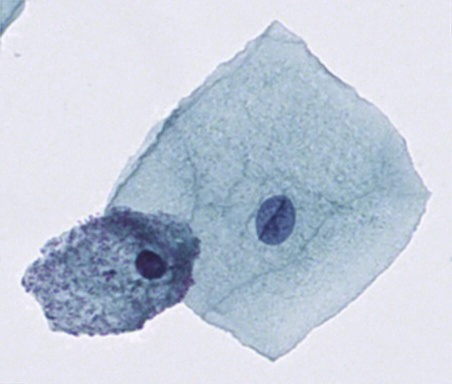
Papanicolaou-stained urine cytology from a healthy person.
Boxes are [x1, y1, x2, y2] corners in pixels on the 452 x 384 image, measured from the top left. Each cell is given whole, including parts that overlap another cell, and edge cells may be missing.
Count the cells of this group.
2 superficial squamous cells.
Superficial squamous cells: [104, 22, 430, 360]; [22, 208, 198, 336]